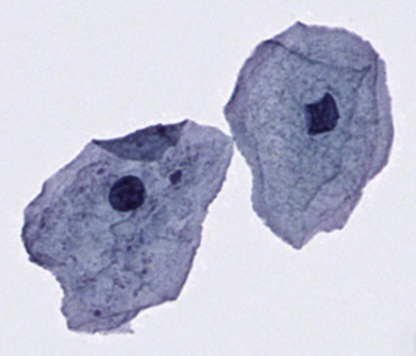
Touching or overlapping cells in a urine cytology slide.
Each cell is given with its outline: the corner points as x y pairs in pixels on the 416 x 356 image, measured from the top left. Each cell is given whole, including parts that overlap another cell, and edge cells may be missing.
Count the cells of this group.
In this view: 2 superficial squamous cells.
Superficial squamous cell at [300 22 257 46 240 68 234 94 224 108 224 118 236 146 252 170 252 207 275 235 294 248 302 248 316 232 332 232 342 228 362 198 362 191 367 183 386 166 394 139 392 100 386 87 386 66 377 51 364 38 344 28 309 26]
Superficial squamous cell at [226 134 217 128 184 120 178 124 158 124 143 128 122 138 92 140 84 146 76 159 45 181 37 198 24 211 22 243 29 259 54 274 60 282 64 292 62 312 71 331 81 334 125 332 130 328 134 316 142 309 177 298 199 248 202 223 210 202 220 192 234 156 234 144]